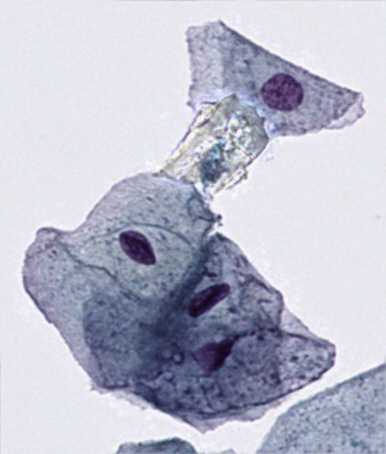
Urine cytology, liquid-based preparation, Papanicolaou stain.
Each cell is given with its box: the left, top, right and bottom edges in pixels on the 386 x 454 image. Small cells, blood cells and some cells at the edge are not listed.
1. Superficial squamous cell: left=187, top=21, right=365, bottom=156
2. Superficial squamous cell: left=23, top=173, right=217, bottom=393
3. Superficial squamous cell: left=122, top=233, right=337, bottom=431
4. Superficial squamous cell: left=259, top=367, right=385, bottom=453
Cells identified: 4 superficial squamous cells.